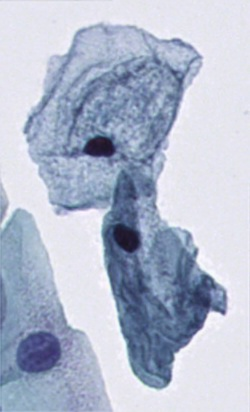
Touching or overlapping cells in a urine cytology slide.
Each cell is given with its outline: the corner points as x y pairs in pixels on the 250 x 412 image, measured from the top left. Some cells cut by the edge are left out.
1. Superficial squamous epithelial cell: [191 44 181 38 155 38 137 26 99 22 81 28 69 52 50 58 43 85 43 97 32 109 23 126 29 156 47 186 49 202 56 213 123 208 134 202 142 187 155 185 165 164 169 132 177 117 183 92 203 66 203 60]
2. Superficial squamous epithelial cell: [155 183 153 186 142 187 133 203 104 213 102 241 107 278 119 310 126 356 141 381 156 391 169 384 171 363 176 353 196 333 207 315 223 313 228 295 224 284 199 266 197 245 190 233 181 226 168 225 157 209]
2 superficial squamous cells.